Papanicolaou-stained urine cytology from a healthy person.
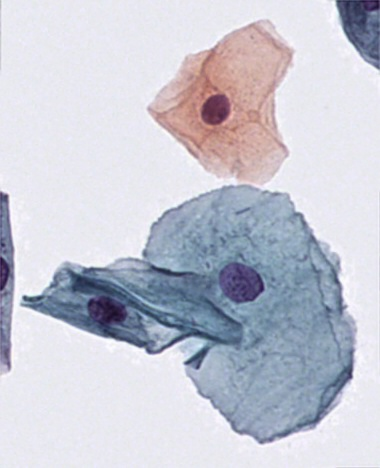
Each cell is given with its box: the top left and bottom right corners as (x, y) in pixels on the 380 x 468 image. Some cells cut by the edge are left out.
- (148, 20), (294, 186): superficial squamous cell
- (24, 258), (238, 356): superficial squamous cell
- (133, 184), (356, 444): superficial squamous cell
3 superficial squamous cells.